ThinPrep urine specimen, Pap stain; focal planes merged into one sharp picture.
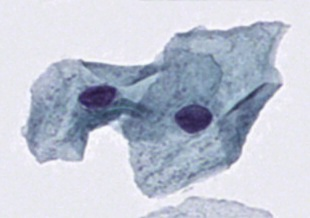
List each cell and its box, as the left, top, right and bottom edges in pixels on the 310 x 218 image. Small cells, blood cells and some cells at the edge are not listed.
Superficial squamous cells: left=117, top=21, right=287, bottom=199; left=23, top=43, right=199, bottom=163
Cells identified: 2 superficial squamous cells.